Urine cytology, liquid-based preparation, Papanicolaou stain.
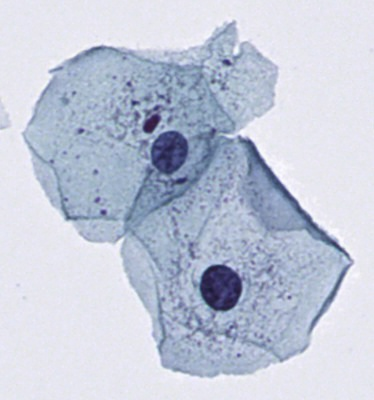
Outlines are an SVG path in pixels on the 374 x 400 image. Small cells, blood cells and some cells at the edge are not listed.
- d="M234 22L221 26L203 46L184 52L97 46L73 56L53 70L48 86L36 102L33 117L24 130L23 138L31 152L35 176L51 204L85 240L96 244H114L135 230L141 222L194 190L214 167L222 141L229 134L240 131L256 116L265 114L272 106L277 70L255 47L246 42L240 46L237 44V28Z": superficial squamous cell
- d="M244 136L229 138L218 134L202 152L191 156L172 172L153 174L136 198L127 218L125 236L119 245L123 267L143 306L150 312L159 360L163 367L172 372H183L201 378H214L219 374H251L301 354L308 348L315 324L335 300L353 262L348 253L312 221L290 191L269 170L255 144Z": superficial squamous cell
Cells identified: 2 superficial squamous cells.